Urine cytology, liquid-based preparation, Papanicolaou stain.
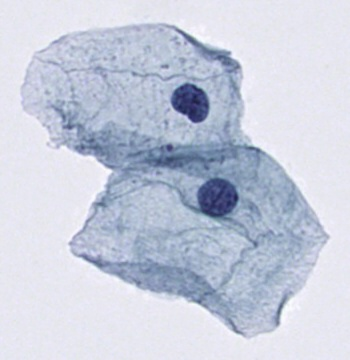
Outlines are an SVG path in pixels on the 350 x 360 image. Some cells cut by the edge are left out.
Superficial squamous cell at d="M31 58L21 88V104L25 111L36 117L47 129L49 142L53 146H65L80 154L97 158L109 169L144 172L172 166L209 176L221 162L249 146L241 128L245 106L241 98L243 72L239 62L229 52L205 46L175 26L136 24L74 32L57 39Z"
Superficial squamous cell at d="M329 237L279 162L255 146H157L138 153L128 164L111 174L103 192L90 206L83 228L70 241L69 249L73 255L143 290L201 305L215 314L235 334L254 338L279 328L283 306L302 289Z"
2 superficial squamous cells.